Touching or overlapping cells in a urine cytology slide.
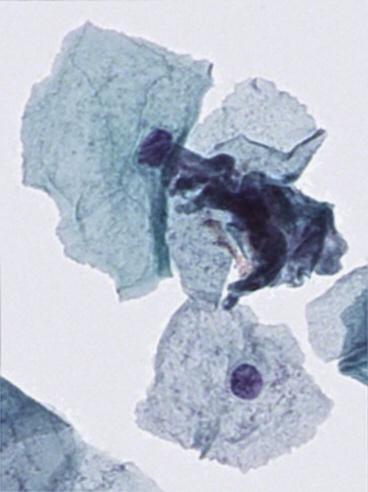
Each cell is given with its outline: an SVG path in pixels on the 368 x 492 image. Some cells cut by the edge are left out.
1. Superficial squamous epithelial cell: d="M88 22L65 37L50 76L38 82L30 93L22 120V182L30 188L48 192L60 208L62 218L56 236L64 248V254L74 262L88 264L108 273L115 280L119 297L122 300H135L151 293L159 281L168 278L174 270L168 246L173 199L197 195L212 176L209 163L185 147L184 143L200 118L203 98L212 85V64L207 60H196L188 55L170 52L144 39L98 28Z"
2. Superficial squamous epithelial cell: d="M257 75H248L228 85L180 136L161 168L157 191L160 231L169 244L186 303L203 313L218 310L240 249L295 187L306 167L322 149L327 136L316 127L302 103Z"
3. Superficial squamous epithelial cell: d="M186 300L174 312L158 342L154 356V378L134 413L139 427L162 440L194 450L204 459L232 466L241 472H249L297 446L306 444L329 416L332 401L305 370L304 351L291 330L282 324L259 323L253 311L233 298H226L222 302H210L201 298Z"
3 superficial squamous cells.